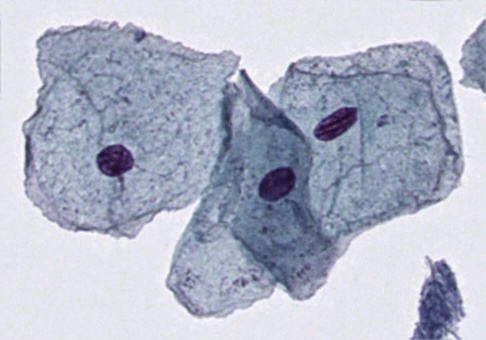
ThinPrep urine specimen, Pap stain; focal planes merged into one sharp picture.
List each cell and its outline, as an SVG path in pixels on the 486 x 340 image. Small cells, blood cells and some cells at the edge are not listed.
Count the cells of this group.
In this view: 3 superficial squamous cells.
Superficial squamous epithelial cell at d="M55 27L37 41V68L42 87L37 94L35 114L23 123L21 128L25 139L23 188L28 198L47 218L74 232H100L117 238H135L141 228L160 211L183 210L215 182L232 179L238 174L241 163L229 122V114L239 101L237 86L229 80L239 66V58L230 50L218 54L199 52L145 32L136 24L119 25L111 20H95L83 26Z"
Superficial squamous epithelial cell at d="M433 44L417 40L402 44H385L346 56H311L299 59L290 65L266 94L259 91L249 76L243 72L240 74L239 90L251 123V131L243 142V153L251 182L236 202L231 230L250 259L267 268L279 286L293 299L307 300L324 285L332 266L355 237L398 216L413 214L421 208L441 202L459 185L465 168L459 113L453 97L449 67L443 54Z"
Superficial squamous epithelial cell at d="M236 84H229L225 94L223 144L219 160L200 204L175 246L171 268L165 280V286L180 305L197 318H225L269 296L277 286L295 300H306L324 284L333 264L325 235L309 197V140L268 99L260 94L251 99Z"